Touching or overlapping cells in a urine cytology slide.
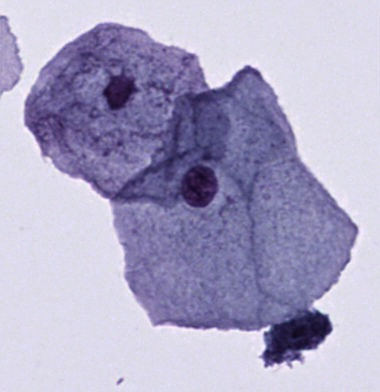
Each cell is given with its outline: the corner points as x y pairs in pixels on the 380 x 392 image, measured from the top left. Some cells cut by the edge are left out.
Superficial squamous cell at [104 22 66 44 43 67 26 98 24 123 44 156 66 175 86 180 100 196 110 200 168 200 174 193 174 185 186 168 196 164 214 164 218 160 228 134 228 117 224 102 217 90 208 87 195 55 177 46 158 44 139 28]
Superficial squamous cell at [254 66 244 66 229 83 218 90 206 90 181 97 168 125 163 148 155 161 126 180 112 198 112 222 116 236 124 248 124 279 138 304 147 312 150 322 156 326 197 330 261 330 302 313 321 299 338 282 352 256 352 245 358 238 358 226 298 158 296 138 286 114 283 113 274 90]
2 superficial squamous cells.